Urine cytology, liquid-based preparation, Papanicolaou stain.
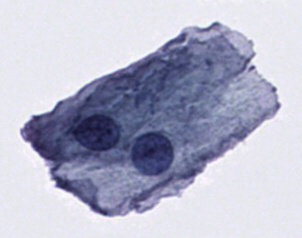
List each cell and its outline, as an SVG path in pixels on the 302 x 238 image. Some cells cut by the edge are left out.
1. Superficial squamous epithelial cell: d="M255 45L222 23H216L205 30L186 29L163 47L86 84L71 98L58 104L50 116L27 123L24 127L25 137L42 156L54 162L88 163L86 161L99 160L117 163L131 170L157 167L170 157L195 119L214 97L254 63Z"
2. Superficial squamous epithelial cell: d="M249 40L237 31H231L220 24L208 29H187L157 53L145 57L125 71L91 82L75 97L59 103L51 113L33 117L24 126L22 135L48 161L52 182L89 205L95 213L106 217H123L129 213L146 212L161 199L181 194L208 164L241 143L261 123L279 111L281 103L276 89L259 75L251 63L253 47Z"
Cells identified: 2 superficial squamous cells.